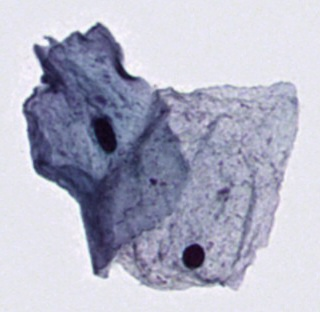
ThinPrep urine specimen, Pap stain; focal planes merged into one sharp picture.
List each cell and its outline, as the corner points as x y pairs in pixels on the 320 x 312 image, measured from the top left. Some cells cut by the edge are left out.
Superficial squamous cell at [98 24 86 33 76 32 62 42 42 40 34 46 34 52 42 65 42 78 22 110 26 119 32 164 41 177 58 184 80 202 92 270 97 277 106 278 112 258 119 249 171 215 184 194 190 169 180 140 169 123 160 94 147 81 127 72 124 54 105 25]
Superficial squamous cell at [293 83 279 82 271 86 248 88 212 86 188 94 181 94 171 88 156 92 154 110 147 126 129 153 116 162 102 197 110 214 112 254 121 269 148 287 158 290 240 288 244 272 270 239 274 212 280 200 280 187 296 140 300 106]
In this view: 2 superficial squamous cells.